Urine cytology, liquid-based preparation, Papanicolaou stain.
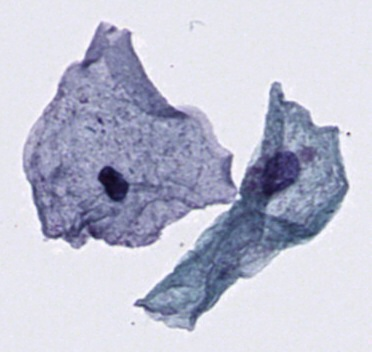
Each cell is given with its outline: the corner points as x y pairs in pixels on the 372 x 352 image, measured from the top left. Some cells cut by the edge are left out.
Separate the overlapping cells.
3 superficial squamous cells.
- [102 22 86 54 80 61 67 68 58 84 54 100 46 106 30 130 22 152 22 166 32 188 32 199 40 216 42 230 47 238 64 238 70 246 76 248 82 247 92 238 114 246 141 248 157 241 164 226 176 222 195 208 228 204 237 197 238 190 230 173 232 154 218 144 212 124 202 110 195 106 172 108 161 97 132 48 130 33 113 24]: superficial squamous epithelial cell
- [273 82 261 142 248 162 240 184 240 202 258 245 268 251 280 252 290 246 309 242 338 214 350 185 340 152 340 130 335 126 316 125 305 107 285 97 279 83]: superficial squamous epithelial cell
- [277 81 268 94 264 128 240 192 189 254 175 264 139 308 160 326 178 334 187 335 192 332 235 282 260 273 280 252 283 251 281 257 301 244 308 236 297 227 284 226 274 215 273 188 289 135 282 88]: superficial squamous epithelial cell